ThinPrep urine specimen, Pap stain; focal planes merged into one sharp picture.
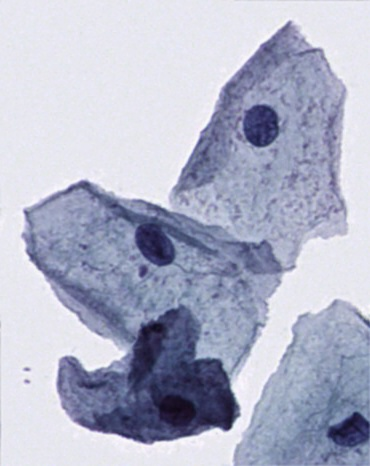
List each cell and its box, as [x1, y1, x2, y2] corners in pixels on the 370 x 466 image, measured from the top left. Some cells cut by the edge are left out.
1. Superficial squamous cell: [167, 23, 349, 273]
2. Superficial squamous cell: [23, 181, 283, 377]
3. Superficial squamous cell: [235, 301, 369, 465]
4. Superficial squamous cell: [57, 309, 241, 443]
Cells identified: 4 superficial squamous cells.